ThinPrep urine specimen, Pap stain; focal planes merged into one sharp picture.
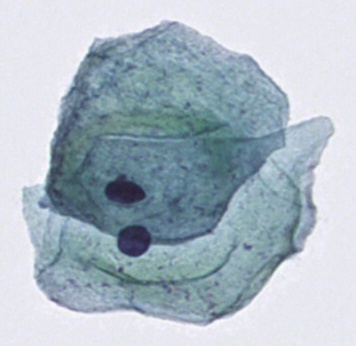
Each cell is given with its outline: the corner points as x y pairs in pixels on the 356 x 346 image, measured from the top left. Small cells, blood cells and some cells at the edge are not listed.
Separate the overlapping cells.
In this view: 2 superficial squamous cells.
- [166 21 140 33 112 39 96 39 71 88 60 103 58 127 50 143 50 170 46 179 46 193 59 213 85 221 110 235 140 235 159 245 185 245 198 240 214 228 232 194 262 167 272 153 282 147 284 133 290 121 288 97 250 55 228 51 178 21]: superficial squamous epithelial cell
- [333 123 326 117 318 117 264 137 243 137 220 127 208 127 182 135 104 133 92 137 68 170 50 175 43 187 26 187 22 191 24 217 36 251 34 277 38 287 51 301 80 313 132 311 206 327 218 319 238 313 256 297 277 266 304 249 309 235 316 227 316 168 324 146 334 133]: superficial squamous epithelial cell